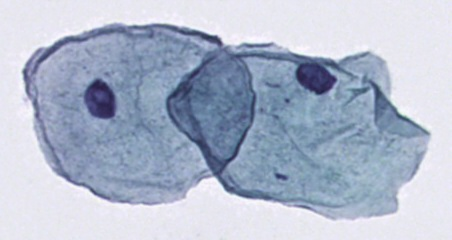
Urine cytology, liquid-based preparation, Papanicolaou stain.
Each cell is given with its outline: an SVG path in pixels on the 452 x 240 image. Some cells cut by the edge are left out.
1. Superficial squamous cell: d="M36 50L23 69L22 77L29 101L34 108V131L40 150L58 176L89 189L104 200L124 204H169L179 201L194 184L220 171L236 156L254 118V88L250 72L213 34L172 24H107L78 35L66 36L52 46Z"
2. Superficial squamous cell: d="M168 101V113L198 146L210 170L229 193L249 200H266L308 208L330 220H358L397 211L396 192L414 176L430 142L429 132L398 112L388 97L392 81L388 66L373 52H360L340 60L295 54L276 44H240L224 48L207 57L180 84Z"
Cells identified: 2 superficial squamous cells.